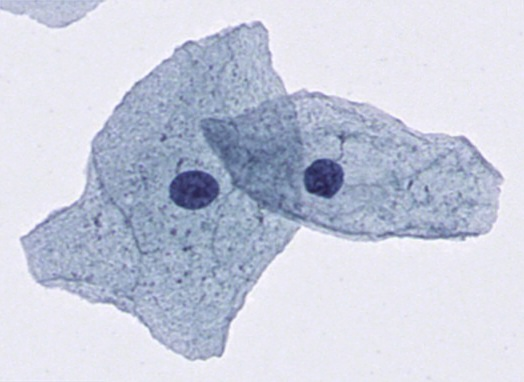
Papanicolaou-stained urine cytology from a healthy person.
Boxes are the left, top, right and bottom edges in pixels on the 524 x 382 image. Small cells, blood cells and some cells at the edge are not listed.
Superficial squamous cells: left=204, top=91, right=504, bottom=243; left=20, top=21, right=306, bottom=361
In this view: 2 superficial squamous cells.